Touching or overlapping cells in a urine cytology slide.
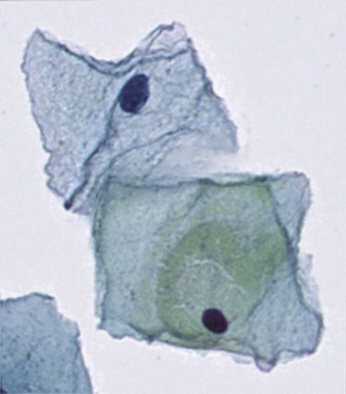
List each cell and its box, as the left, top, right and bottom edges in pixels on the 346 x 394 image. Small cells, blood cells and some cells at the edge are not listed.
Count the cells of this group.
Cells identified: 2 superficial squamous cells.
1. Superficial squamous cell: left=21, top=21, right=238, bottom=217
2. Superficial squamous cell: left=91, top=139, right=323, bottom=371